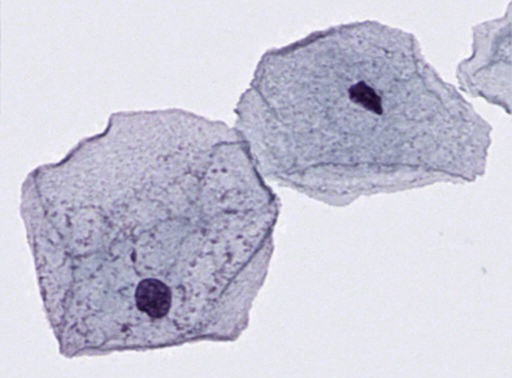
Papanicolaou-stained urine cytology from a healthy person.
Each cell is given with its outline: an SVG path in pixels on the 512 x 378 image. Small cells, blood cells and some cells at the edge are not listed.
1. Superficial squamous cell: d="M236 105V138L258 175L336 207H345L362 195L396 193L436 183L474 181L486 169V154L492 139L490 125L455 88L440 79L439 74L422 57L414 35L374 21L336 25L306 35L295 43L267 50L256 65L250 88L243 93Z"
2. Superficial squamous cell: d="M242 131L223 121L201 117L184 109L116 111L110 115L104 133L86 137L62 161L40 165L26 175L20 190V215L26 223L28 247L34 256L36 280L45 313L58 337L63 356L104 355L114 351H150L194 341H235L248 325L252 302L266 278L274 247L272 231L282 208L278 195L263 179L252 146Z"
In this view: 2 superficial squamous cells.